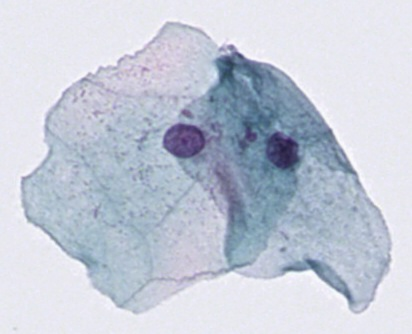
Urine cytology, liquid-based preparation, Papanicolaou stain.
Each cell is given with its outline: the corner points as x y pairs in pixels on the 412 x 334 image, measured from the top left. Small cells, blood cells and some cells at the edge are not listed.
1. Superficial squamous epithelial cell: [176 21 162 26 157 36 138 53 124 55 112 67 97 69 62 93 44 121 44 141 48 146 46 158 20 183 26 219 49 234 67 254 83 263 90 281 98 291 112 299 119 308 132 313 144 313 192 285 216 279 231 269 240 271 257 260 266 247 272 229 294 195 300 162 297 143 279 125 275 112 264 101 246 72 241 56 235 52 224 53 218 50 203 30]
2. Superficial squamous epithelial cell: [224 46 216 53 215 81 187 106 170 139 189 173 202 185 226 217 226 259 242 277 249 279 272 279 288 273 313 271 343 294 352 312 364 312 373 302 378 283 384 279 392 263 392 241 379 208 369 199 360 183 360 177 322 115 291 78 271 64 249 60 233 45]
2 superficial squamous cells.